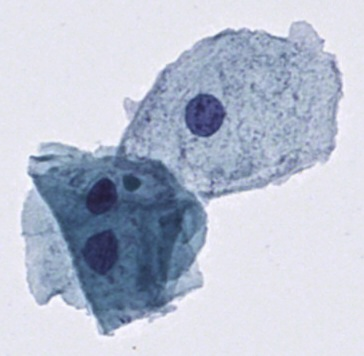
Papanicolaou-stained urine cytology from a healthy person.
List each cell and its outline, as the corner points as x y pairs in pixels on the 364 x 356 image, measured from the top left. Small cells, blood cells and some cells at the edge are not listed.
1. Superficial squamous cell: [308 22 292 25 286 38 278 38 262 30 224 30 202 38 158 74 146 98 133 111 118 150 120 169 141 199 157 206 178 204 188 199 209 202 224 194 281 184 302 170 322 164 330 157 338 136 336 112 342 98 342 76 336 58 325 50 322 38]
2. Superficial squamous cell: [38 146 38 150 28 160 28 175 34 182 34 189 24 202 22 234 26 242 26 278 36 302 46 304 60 294 72 306 89 309 97 320 100 334 110 336 126 323 172 312 183 296 204 284 204 274 197 267 196 260 208 234 206 210 167 167 156 160 126 158 112 148 88 152 56 142 44 142]
Cells identified: 2 superficial squamous cells.